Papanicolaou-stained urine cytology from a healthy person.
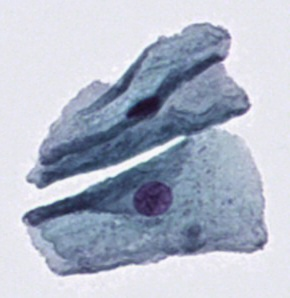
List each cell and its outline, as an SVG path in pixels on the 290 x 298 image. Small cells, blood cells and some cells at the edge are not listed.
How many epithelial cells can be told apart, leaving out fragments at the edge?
In this view: 2 superficial squamous cells.
- d="M231 35L223 28L209 23L190 25L176 35L161 37L149 45L117 84L109 85L97 81L87 85L68 102L52 125L39 151V163L27 175V181L35 187H47L50 183L71 175H81L117 165L177 137L192 135L201 129L223 124L244 114L251 105L249 98L225 70Z": superficial squamous epithelial cell
- d="M247 145L238 136L224 129L210 127L194 131L143 165L97 182L75 197L27 211L23 216V223L29 231L33 247L41 253L52 272L63 277L111 271L123 265L158 263L173 255H201L211 251L255 253L266 246L269 232L265 223L262 179Z": superficial squamous epithelial cell